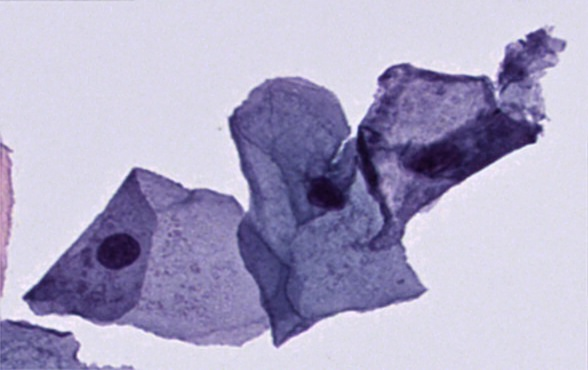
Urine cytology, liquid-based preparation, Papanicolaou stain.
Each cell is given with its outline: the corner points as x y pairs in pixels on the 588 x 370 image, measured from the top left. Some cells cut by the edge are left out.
- [538 125 528 121 518 111 497 103 490 79 485 76 435 73 406 63 387 68 378 79 378 91 374 102 358 125 356 139 350 148 350 158 363 178 366 192 386 221 386 228 381 232 360 232 363 242 370 247 388 247 400 240 407 221 418 212 431 207 446 190 508 153 536 142 540 137]: superficial squamous cell
- [300 77 278 77 260 84 251 91 230 118 230 135 237 145 240 170 250 189 250 211 238 227 238 252 242 263 260 289 260 299 270 319 272 343 277 346 284 345 294 335 306 331 316 321 344 311 372 311 392 303 415 299 423 294 422 281 406 261 402 234 409 218 415 212 432 206 440 194 434 188 425 187 422 189 418 208 401 208 398 205 398 195 410 184 410 178 396 164 393 152 361 134 352 139 342 109 333 94]: superficial squamous cell
- [134 171 111 198 106 209 29 290 24 300 34 313 79 315 98 325 120 323 125 319 140 295 148 267 151 242 158 227 158 216 143 194]: superficial squamous cell
- [24 298 30 309 38 315 79 315 98 325 121 323 138 327 164 339 188 341 194 345 240 347 253 338 264 335 276 322 289 315 292 309 292 272 286 259 269 241 260 222 246 213 237 199 212 189 186 189 168 177 137 167 129 172 116 195 83 236]: superficial squamous cell
In this view: 4 superficial squamous cells.